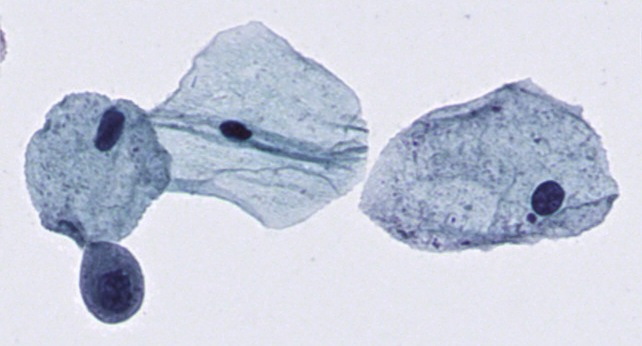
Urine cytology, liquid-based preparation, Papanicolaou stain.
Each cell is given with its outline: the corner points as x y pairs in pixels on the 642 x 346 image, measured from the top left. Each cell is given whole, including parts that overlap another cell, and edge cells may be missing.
Superficial squamous epithelial cell at [253 21 217 34 204 50 198 52 176 92 145 118 142 129 131 138 129 154 141 185 153 197 163 191 219 197 239 206 271 229 284 229 307 218 336 197 349 193 362 180 369 164 369 127 361 111 359 97 350 87 313 59 297 53 283 37 273 33 263 23]
Superficial squamous epithelial cell at [71 93 50 108 44 125 31 137 25 151 25 178 30 199 45 228 71 237 82 247 93 243 119 243 137 227 144 212 167 187 171 159 158 141 148 116 133 102 127 99 110 99 99 93]
Superficial squamous epithelial cell at [619 187 609 173 609 162 603 143 585 120 580 107 563 103 530 80 523 79 505 84 467 103 447 105 429 111 397 134 384 147 374 163 359 197 359 208 375 225 394 239 419 251 488 251 505 243 531 245 543 239 566 239 583 233 607 217 619 195]
Superficial squamous epithelial cell at [99 241 85 247 79 287 83 303 89 313 103 323 114 325 124 322 139 311 145 293 145 279 140 263 133 253 121 245]
In this view: 4 superficial squamous cells.